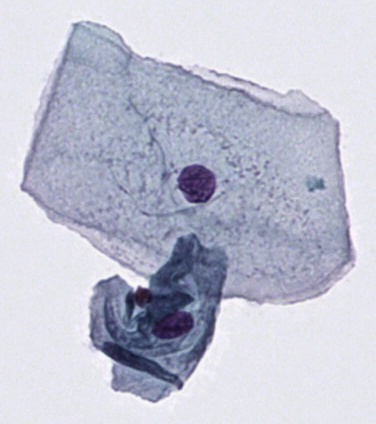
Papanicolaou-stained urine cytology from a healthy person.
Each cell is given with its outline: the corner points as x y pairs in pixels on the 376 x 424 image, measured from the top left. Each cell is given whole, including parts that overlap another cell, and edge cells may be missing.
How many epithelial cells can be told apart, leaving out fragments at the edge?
2 superficial squamous cells.
Superficial squamous epithelial cell at [74 24 38 104 22 177 23 191 38 202 50 220 72 229 126 270 147 278 155 291 188 274 194 274 224 298 243 298 256 304 297 304 322 295 352 270 356 264 356 252 350 236 344 174 338 151 340 127 328 110 298 90 280 94 254 82 210 68 182 68 176 64 140 57 130 50 112 28 87 20]
Superficial squamous epithelial cell at [222 250 209 248 195 238 188 237 183 239 172 258 152 276 148 288 132 289 118 296 106 289 107 280 99 283 90 298 90 339 97 350 113 360 114 370 110 380 112 389 148 402 160 402 184 386 208 350 214 336 226 275 226 256]